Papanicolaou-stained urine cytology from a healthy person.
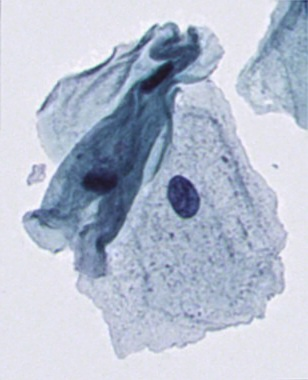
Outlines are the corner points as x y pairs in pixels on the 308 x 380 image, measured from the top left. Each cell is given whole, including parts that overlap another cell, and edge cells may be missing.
1. Superficial squamous epithelial cell: [212 28 193 25 186 31 181 31 174 24 159 24 148 30 137 42 115 48 106 60 74 73 53 88 36 113 40 142 52 162 73 180 95 188 105 188 128 177 141 160 150 123 169 102 173 85 180 80 209 74 221 60 224 48]
2. Superficial squamous epithelial cell: [174 83 158 82 149 86 131 86 117 105 97 120 62 156 41 206 22 216 24 230 39 247 52 252 73 251 78 272 101 271 104 266 104 250 130 212 144 180 146 166 170 132 176 93]
3. Superficial squamous epithelial cell: [195 74 175 75 162 89 136 105 125 118 102 128 94 140 101 181 81 215 80 224 72 233 70 249 80 274 76 288 105 317 119 359 123 361 147 352 169 351 192 345 203 339 210 339 224 329 259 318 283 287 279 252 286 241 286 234 279 217 279 202 268 182 256 171 249 150 238 137 234 118 220 85]
In this view: 3 superficial squamous cells.